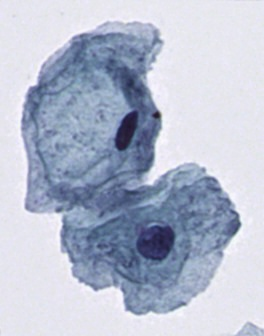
Urine cytology, liquid-based preparation, Papanicolaou stain.
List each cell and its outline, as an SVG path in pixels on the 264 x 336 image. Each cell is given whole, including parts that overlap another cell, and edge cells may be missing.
- d="M156 26L142 22L104 23L90 32L74 36L42 64L38 82L28 90L22 110V137L28 154V190L24 206L28 212H68L80 208L88 210L97 220H105L149 198L148 180L154 164L156 140L162 129V115L152 100L146 83V74L157 60L164 44Z": superficial squamous cell
- d="M197 164H185L174 168L157 179L153 186L117 180L80 191L64 216L60 232V244L64 254L70 258L75 278L94 290L116 286L124 296L126 310L137 316L152 312L168 314L182 308L206 289L220 266L225 248L240 228V216L219 182Z": superficial squamous cell
Cells identified: 2 superficial squamous cells.